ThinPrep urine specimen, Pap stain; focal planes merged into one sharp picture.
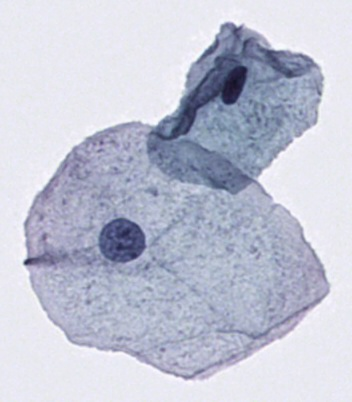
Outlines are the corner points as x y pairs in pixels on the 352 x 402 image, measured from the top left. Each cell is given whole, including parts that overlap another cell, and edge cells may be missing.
Superficial squamous epithelial cell at [226 23 218 29 216 38 206 53 188 69 184 94 177 110 164 117 150 133 148 155 164 175 177 181 223 191 240 191 259 176 295 138 316 125 324 80 317 65 306 54 274 50 256 31]
Superficial squamous epithelial cell at [98 131 75 146 67 155 54 177 36 196 24 226 28 248 26 267 35 295 50 319 74 344 102 351 122 351 164 373 189 381 205 381 220 370 251 356 264 345 287 335 330 292 324 267 305 239 297 220 284 207 275 204 260 184 242 173 232 162 188 137 168 137 138 121]
In this view: 2 superficial squamous cells.